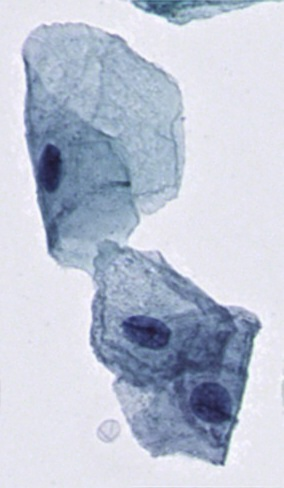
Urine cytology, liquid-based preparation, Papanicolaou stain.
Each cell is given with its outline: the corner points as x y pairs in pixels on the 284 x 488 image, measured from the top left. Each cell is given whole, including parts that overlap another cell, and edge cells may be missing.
- [42 24 28 34 22 48 26 70 24 124 34 168 36 195 44 218 48 251 65 268 85 270 94 276 121 251 140 222 140 216 154 214 180 190 184 170 182 96 174 78 138 55 124 38 88 24]: superficial squamous cell
- [107 239 94 260 96 281 93 288 90 327 91 347 105 368 132 386 146 388 156 396 163 394 182 375 219 374 223 358 236 335 227 309 188 278 173 270 163 254 128 248]: superficial squamous cell
- [251 309 239 305 223 305 189 314 161 317 151 323 151 331 130 351 128 362 123 372 114 378 113 386 128 426 154 458 182 455 222 465 225 463 248 383 255 339 263 325 260 317]: superficial squamous cell
Cells identified: 3 superficial squamous cells.